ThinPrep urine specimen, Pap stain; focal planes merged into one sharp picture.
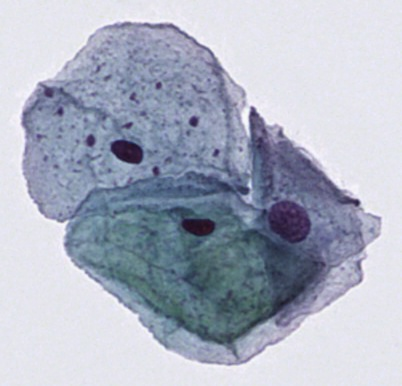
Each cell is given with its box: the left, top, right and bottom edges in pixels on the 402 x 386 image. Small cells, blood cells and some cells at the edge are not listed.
1. Superficial squamous cell: left=21, top=23, right=251, bottom=221
2. Superficial squamous cell: left=249, top=109, right=381, bottom=313
3. Superficial squamous cell: left=63, top=175, right=361, bottom=365
In this view: 3 superficial squamous cells.